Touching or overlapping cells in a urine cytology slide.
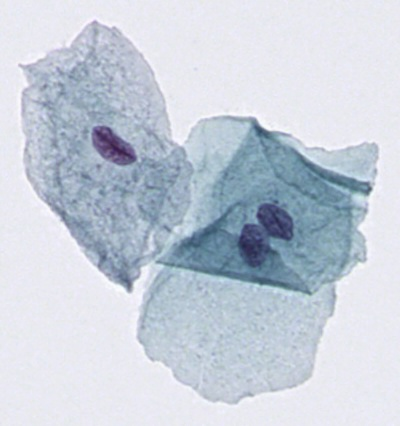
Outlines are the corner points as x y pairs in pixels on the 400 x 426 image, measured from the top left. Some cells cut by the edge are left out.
- [94 21 74 39 69 48 58 49 44 59 28 64 24 69 28 79 22 94 22 127 26 135 24 169 39 198 59 216 92 263 120 286 132 289 143 266 155 260 186 217 192 203 194 169 185 149 172 138 164 98 154 79 154 73 143 56 118 29]: superficial squamous cell
- [177 144 185 149 194 169 192 203 186 217 172 233 172 239 157 255 159 262 169 261 180 243 204 228 220 223 239 227 252 216 260 214 286 259 304 272 322 277 334 285 349 278 359 268 366 251 362 225 379 167 378 143 368 141 360 142 356 146 314 146 280 130 257 125 245 117 224 115 201 122]: superficial squamous cell
- [260 214 252 216 239 227 227 223 212 225 180 243 173 251 171 259 154 271 142 299 136 335 146 355 171 368 176 379 210 401 236 404 247 397 291 389 308 381 314 373 316 349 324 326 334 313 336 289 332 282 306 273 289 262]: superficial squamous cell
3 superficial squamous cells.